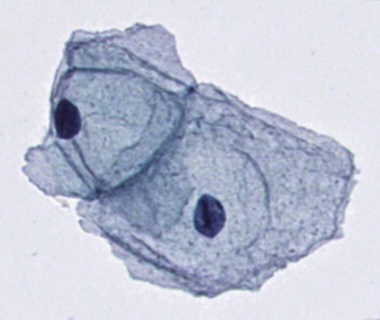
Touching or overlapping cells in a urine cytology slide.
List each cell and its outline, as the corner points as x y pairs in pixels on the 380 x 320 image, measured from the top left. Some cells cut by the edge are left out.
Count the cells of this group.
2 superficial squamous cells.
- [78 30 72 33 57 71 52 91 49 132 26 153 25 173 33 185 45 195 98 200 108 211 127 220 134 230 160 239 177 223 189 197 195 191 190 183 187 166 182 161 182 149 198 98 197 82 184 68 178 56 177 37 163 27 121 26 108 32]: superficial squamous cell
- [201 84 192 87 185 94 172 130 149 163 117 186 76 202 75 209 82 213 78 221 90 235 107 238 114 254 124 260 132 277 155 281 166 287 178 288 211 299 233 291 248 293 263 289 279 271 291 266 308 251 336 241 344 232 344 214 354 191 357 168 353 151 333 136 300 127 281 114 261 107 251 107 213 85]: superficial squamous cell